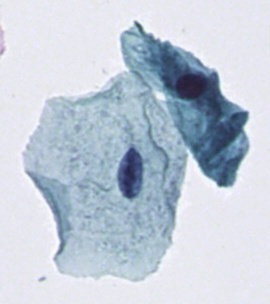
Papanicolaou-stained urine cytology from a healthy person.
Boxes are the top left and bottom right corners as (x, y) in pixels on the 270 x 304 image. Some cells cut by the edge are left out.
Superficial squamous cells: (119, 22), (249, 188); (22, 69), (188, 282)
2 superficial squamous cells.